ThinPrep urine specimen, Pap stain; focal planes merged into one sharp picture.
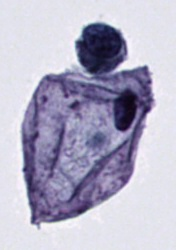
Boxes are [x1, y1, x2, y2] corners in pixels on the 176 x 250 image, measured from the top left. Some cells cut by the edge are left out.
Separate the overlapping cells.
Cells identified: 1 superficial squamous cell and 1 urothelial cell.
- [74, 23, 128, 77]: urothelial cell
- [22, 67, 155, 225]: superficial squamous epithelial cell